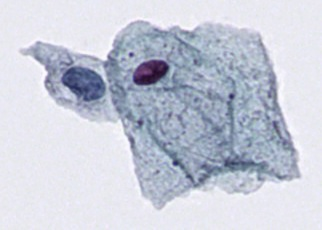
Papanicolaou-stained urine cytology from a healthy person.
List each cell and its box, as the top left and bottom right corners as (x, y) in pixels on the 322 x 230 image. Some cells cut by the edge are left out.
- (21, 41), (137, 124): superficial squamous epithelial cell
- (105, 21), (300, 207): superficial squamous epithelial cell
Cells identified: 2 superficial squamous cells.